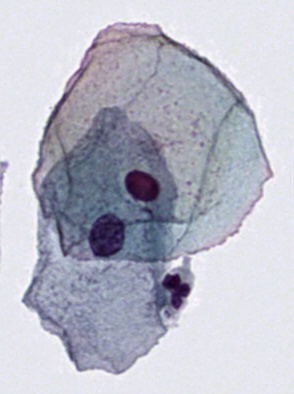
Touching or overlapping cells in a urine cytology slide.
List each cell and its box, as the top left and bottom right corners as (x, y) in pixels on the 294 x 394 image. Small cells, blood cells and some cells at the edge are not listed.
Superficial squamous cell at (33, 23), (273, 263)
Superficial squamous cell at (23, 109), (179, 375)
Cells identified: 2 superficial squamous cells.